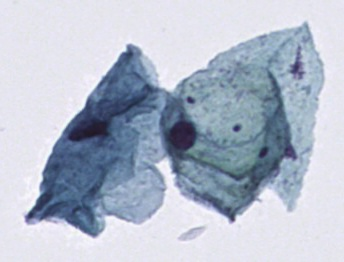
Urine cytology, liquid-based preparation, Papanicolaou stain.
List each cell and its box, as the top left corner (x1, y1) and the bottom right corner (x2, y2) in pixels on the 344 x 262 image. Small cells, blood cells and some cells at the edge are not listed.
Superficial squamous cells: x1=160, y1=25, x2=326, y2=221; x1=26, y1=45, x2=192, y2=237
Cells identified: 2 superficial squamous cells.